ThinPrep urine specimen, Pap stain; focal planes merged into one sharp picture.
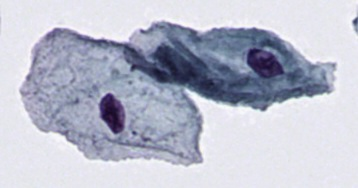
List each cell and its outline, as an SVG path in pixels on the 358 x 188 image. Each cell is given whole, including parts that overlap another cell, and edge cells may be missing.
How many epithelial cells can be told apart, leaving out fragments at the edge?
In this view: 2 superficial squamous cells.
1. Superficial squamous cell: d="M123 52V58L131 71L139 69L155 81L166 85L189 87L201 96L221 104L267 110L274 104L298 95L311 97L329 94L335 90L337 80L336 62L308 61L290 43L277 34L263 29L215 28L201 32L156 20L152 22L150 29L135 30L129 36Z"
2. Superficial squamous cell: d="M38 40L31 52V68L21 86V99L25 110L39 130L63 135L87 158L93 160H161L179 166H198L203 162L199 140L204 120L199 106L180 84L168 78L156 63L142 55L137 48L107 38L83 36L67 28H56Z"